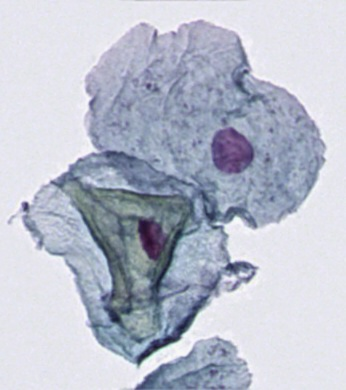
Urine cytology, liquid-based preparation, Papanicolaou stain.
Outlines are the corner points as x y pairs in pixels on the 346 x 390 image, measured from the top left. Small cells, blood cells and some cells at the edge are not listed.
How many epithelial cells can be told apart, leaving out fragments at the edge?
Cells identified: 2 superficial squamous cells.
- [91 69 85 79 85 89 91 97 85 116 85 128 89 139 121 181 136 191 159 197 191 199 197 205 201 216 213 225 224 225 239 219 250 228 259 229 291 215 315 185 325 160 325 143 319 135 319 129 303 105 291 93 254 78 244 47 233 31 207 21 183 23 177 31 158 33 151 26 141 25 108 50]: superficial squamous epithelial cell
- [93 153 85 155 73 163 67 172 40 188 32 201 23 207 21 217 39 249 63 258 72 271 95 339 111 352 140 365 147 357 180 341 197 315 220 292 237 286 235 278 237 276 250 279 254 270 248 263 232 262 229 256 229 239 222 223 211 219 200 198 181 187 175 179 163 175 148 162 126 153]: superficial squamous epithelial cell